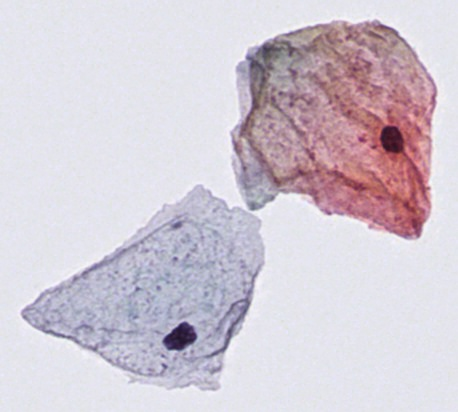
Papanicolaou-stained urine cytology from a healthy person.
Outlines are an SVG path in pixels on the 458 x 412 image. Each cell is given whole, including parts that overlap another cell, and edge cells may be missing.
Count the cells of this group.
2 superficial squamous cells.
1. Superficial squamous cell: d="M250 49L237 72L243 118L231 134L233 174L245 206L258 210L279 194H301L329 216L353 218L377 232H389L405 240H417L433 206L429 186L433 154L431 119L435 110L437 86L404 37L378 20H366L357 24L335 20L279 34Z"
2. Superficial squamous cell: d="M261 222L249 210L225 204L205 187L197 186L181 201L162 207L119 249L83 272L45 290L21 312L22 317L37 329L66 338L91 351L113 367L127 372L137 382L161 388L196 386L215 392L221 384L219 378L227 347L235 334L243 328L255 294V279L263 268L265 248L261 239Z"